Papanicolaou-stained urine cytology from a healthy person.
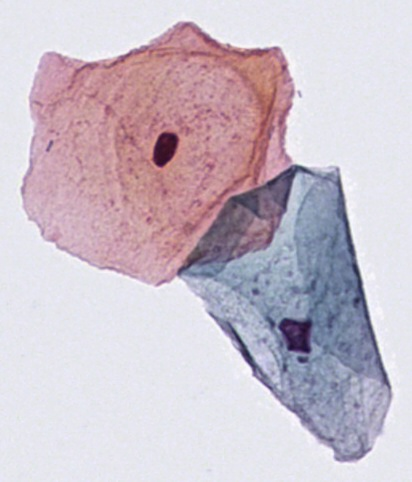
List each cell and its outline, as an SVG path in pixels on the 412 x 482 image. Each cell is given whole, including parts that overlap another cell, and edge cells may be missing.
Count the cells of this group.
Cells identified: 2 superficial squamous cells.
- d="M278 47H233L218 42L203 32L196 23L181 21L150 43L102 61L88 63L52 51L45 54L38 63L28 99L34 121V134L30 148V165L22 185L24 210L38 225L41 236L68 255L78 257L94 268L122 273L149 285H166L178 277L211 273L248 247L250 233L257 224L262 223L271 231L276 229L286 214L294 188L295 163L286 150V119L296 89L290 76L288 61Z": superficial squamous cell
- d="M293 165L266 184L227 202L180 271V277L202 299L208 315L218 323L260 383L292 411L313 436L328 445L338 460L352 463L362 459L373 448L376 438L382 433L384 420L392 403V388L384 371L368 313L340 169L335 165Z": superficial squamous cell